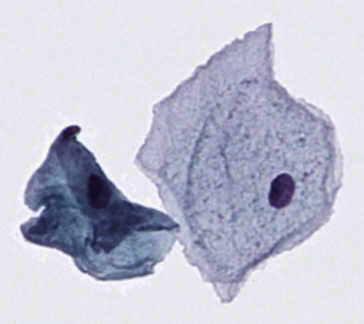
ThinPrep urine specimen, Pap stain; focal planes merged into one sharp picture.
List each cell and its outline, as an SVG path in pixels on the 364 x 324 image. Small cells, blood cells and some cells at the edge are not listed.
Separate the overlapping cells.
Cells identified: 2 superficial squamous cells.
1. Superficial squamous epithelial cell: d="M270 24H262L242 38L230 42L197 67L189 79L170 96L152 108L150 132L136 156L137 166L155 181L161 202L174 216L186 260L211 284H243L268 258L294 248L314 234L331 216L334 198L342 182V156L332 120L320 108L294 99L274 79V28Z"
2. Superficial squamous epithelial cell: d="M67 126L56 136L50 152L28 181L24 201L30 210L37 211V216L23 223L20 228L22 236L38 246L60 250L71 257L83 273L98 280H127L150 275L176 244L180 234L178 224L161 210L133 204L125 199L106 176L93 153L80 142L79 128L74 124Z"